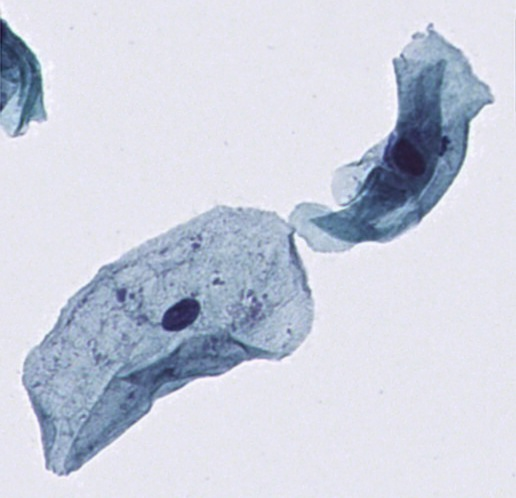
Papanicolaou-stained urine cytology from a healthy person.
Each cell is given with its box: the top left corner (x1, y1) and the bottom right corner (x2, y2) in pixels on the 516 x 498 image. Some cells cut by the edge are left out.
- x1=288, y1=26, x2=495, y2=253: superficial squamous epithelial cell
- x1=22, y1=205, x2=314, y2=475: superficial squamous epithelial cell
In this view: 2 superficial squamous cells.